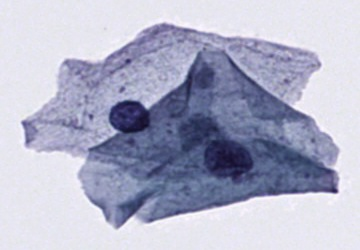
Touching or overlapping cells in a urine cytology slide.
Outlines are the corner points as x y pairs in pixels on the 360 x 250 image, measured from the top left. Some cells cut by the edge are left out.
1. Superficial squamous epithelial cell: [207 36 185 75 186 92 193 101 211 102 223 97 243 95 256 120 267 126 285 124 299 115 308 86 323 65 319 54 288 43 248 41 223 34]
2. Superficial squamous epithelial cell: [224 41 215 35 160 23 144 30 135 40 104 61 96 63 81 59 66 60 58 71 56 95 40 110 22 121 24 145 32 151 60 151 96 163 134 167 143 171 160 171 180 161 200 156 218 134 218 123 214 117 214 65 217 56 221 54]
3. Superficial squamous epithelial cell: [303 51 249 37 217 39 198 55 185 81 153 104 141 120 91 149 78 175 87 197 101 209 112 227 119 228 132 217 153 223 165 217 206 211 259 195 336 192 340 179 332 167 340 151 333 139 322 133 312 118 291 108 246 73 234 57 236 53 242 53 291 83 298 83 306 77 306 59]
3 superficial squamous cells.